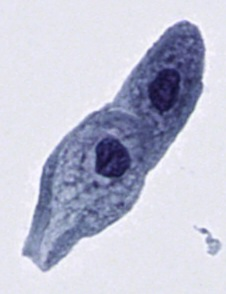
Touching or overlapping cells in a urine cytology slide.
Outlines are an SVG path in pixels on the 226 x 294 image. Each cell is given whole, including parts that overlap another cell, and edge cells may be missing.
1. Superficial squamous cell: d="M189 20L171 26L160 35L154 47L138 62L121 93L112 102L113 108L125 109L140 116L149 130L153 148L144 161L147 172L155 169L170 142L191 115L202 92L206 66V39L201 28Z"
2. Superficial squamous cell: d="M149 121L120 108H104L91 114L55 148L42 169V190L27 244L21 252L22 257L31 260L41 272H49L82 239L99 235L128 214L144 192L157 145V135Z"
Cells identified: 2 superficial squamous cells.